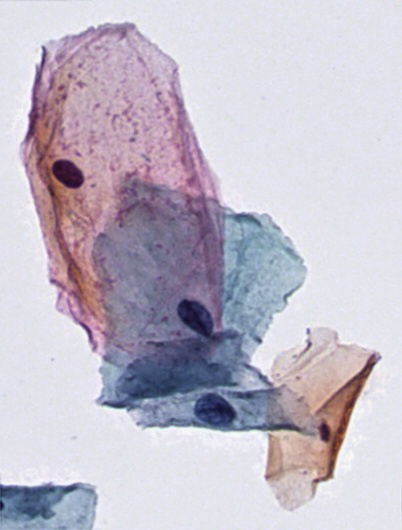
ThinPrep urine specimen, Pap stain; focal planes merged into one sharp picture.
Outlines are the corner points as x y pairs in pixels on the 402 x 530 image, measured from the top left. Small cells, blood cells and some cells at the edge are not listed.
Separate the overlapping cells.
Cells identified: 4 superficial squamous cells.
- [106 23 44 44 31 94 29 129 19 148 19 155 29 178 35 208 41 221 47 250 47 277 61 291 61 309 82 326 96 352 101 355 115 353 124 359 136 360 175 338 188 335 204 324 215 311 223 274 221 219 224 207 221 203 219 179 199 149 193 125 183 105 177 65 133 24]: superficial squamous epithelial cell
- [268 214 235 213 225 209 217 201 188 195 141 177 127 178 121 184 115 216 99 235 91 261 107 315 107 341 101 354 101 373 105 389 100 402 111 403 128 398 144 399 180 391 197 391 216 385 227 372 247 363 267 333 274 315 286 307 292 293 305 281 307 273 298 251]: superficial squamous epithelial cell
- [99 397 99 403 104 407 126 409 131 421 143 429 203 427 213 431 286 431 308 422 313 414 299 393 272 384 262 372 251 366 248 356 232 339 190 339 149 347 115 379 108 381]: superficial squamous epithelial cell
- [321 327 310 330 303 345 281 353 273 361 271 389 263 410 261 429 267 433 265 479 281 507 288 511 294 511 315 497 321 483 335 477 355 405 379 361 377 351 359 345 340 343 334 332]: superficial squamous epithelial cell